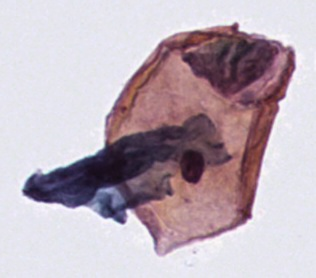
Papanicolaou-stained urine cytology from a healthy person.
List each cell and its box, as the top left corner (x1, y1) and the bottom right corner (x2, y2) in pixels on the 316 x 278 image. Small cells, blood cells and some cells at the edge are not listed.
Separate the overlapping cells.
Cells identified: 2 superficial squamous cells.
Superficial squamous epithelial cell at x1=104, y1=25, x2=296, y2=255
Superficial squamous epithelial cell at x1=22, y1=119, x2=226, y2=224